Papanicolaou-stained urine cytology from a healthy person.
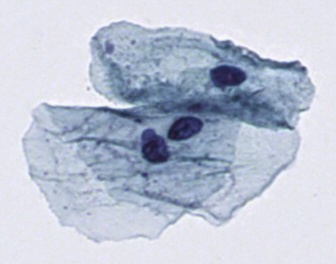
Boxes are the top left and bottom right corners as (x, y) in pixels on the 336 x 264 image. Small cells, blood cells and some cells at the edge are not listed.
- (90, 22), (316, 130): superficial squamous epithelial cell
- (22, 92), (300, 242): superficial squamous epithelial cell
In this view: 2 superficial squamous cells.